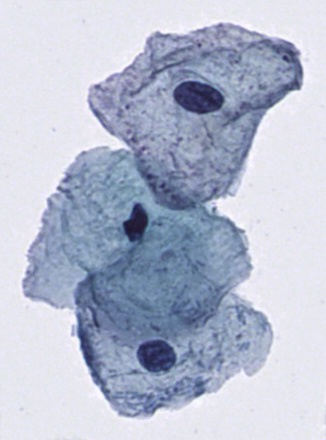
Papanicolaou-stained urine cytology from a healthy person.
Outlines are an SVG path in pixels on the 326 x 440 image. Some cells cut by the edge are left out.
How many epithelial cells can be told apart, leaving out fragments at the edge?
3 superficial squamous cells.
- d="M293 44L267 38L263 34L233 24H216L183 34L153 32L141 56L130 66L89 88L87 102L105 130L129 146L137 168L151 188L155 200L167 208L188 210L213 200L227 198L236 192L245 173L249 150L260 118L274 103L303 84L301 57Z": superficial squamous epithelial cell
- d="M81 152L67 168L56 191L47 198L41 228L27 253V270L22 282L24 294L56 308L72 307L96 327L127 344L138 346L155 338L171 342L182 340L207 322L223 298L248 278L253 263L246 234L229 218L198 199L178 171L157 158L131 150L91 148Z": superficial squamous epithelial cell
- d="M75 294V336L79 340L93 382L116 413L127 418H149L157 410H177L195 398L217 391L227 380L240 374L255 376L267 360L273 343V329L266 315L252 307L239 293L227 290L197 274L182 259L169 254L131 250L107 267L87 276Z": superficial squamous epithelial cell